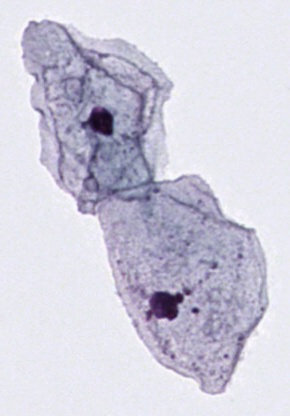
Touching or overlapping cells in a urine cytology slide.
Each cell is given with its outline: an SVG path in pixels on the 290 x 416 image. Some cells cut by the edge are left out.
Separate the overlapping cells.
2 superficial squamous cells.
1. Superficial squamous epithelial cell: d="M29 23L23 33V64L33 78L31 104L39 113L41 164L49 170L61 189L75 197L78 208L85 214H93L104 200L134 198L147 192L156 177L165 170L169 159L165 145L163 104L173 89L171 80L155 62L127 41L119 38H91L70 26L51 20Z"
2. Superficial squamous epithelial cell: d="M105 194L97 200L95 210L101 222L115 290L136 332L163 366L193 378L205 393L223 394L239 364L248 338L269 307L267 260L257 234L253 229L241 226L226 217L205 180L197 174H186L173 180H153L133 190Z"